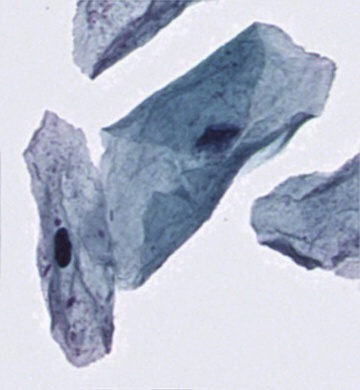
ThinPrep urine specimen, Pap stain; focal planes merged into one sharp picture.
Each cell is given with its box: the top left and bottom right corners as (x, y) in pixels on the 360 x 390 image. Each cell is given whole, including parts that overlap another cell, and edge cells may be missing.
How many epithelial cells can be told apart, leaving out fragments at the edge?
Cells identified: 2 superficial squamous cells.
1. Superficial squamous epithelial cell: (78, 23), (336, 291)
2. Superficial squamous epithelial cell: (24, 112), (117, 370)